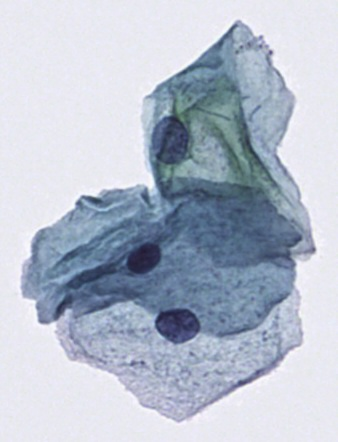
Papanicolaou-stained urine cytology from a healthy person.
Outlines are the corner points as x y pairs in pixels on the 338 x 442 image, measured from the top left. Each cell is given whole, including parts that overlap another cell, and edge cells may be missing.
- [241 21 233 23 227 33 193 64 154 88 143 99 141 106 147 162 160 197 170 207 165 221 166 232 185 237 216 267 235 271 261 265 296 264 311 259 317 252 297 185 277 155 280 141 295 109 295 97 286 88 274 67 268 45 263 39 255 37]: superficial squamous epithelial cell
- [290 221 254 188 237 183 215 183 203 177 166 177 157 182 156 191 142 185 127 189 105 189 97 195 79 198 67 215 54 225 36 232 31 242 31 255 23 267 21 291 25 297 36 301 37 317 41 322 57 325 57 335 70 359 119 375 129 360 129 347 124 336 126 332 140 337 156 336 177 345 189 344 203 337 234 339 261 327 274 313 292 304 296 294 297 269 291 251 293 227]: superficial squamous epithelial cell
- [243 187 215 187 206 183 189 185 171 204 167 215 152 221 139 233 116 245 109 257 99 264 91 265 69 278 63 286 65 311 57 321 57 337 67 357 72 361 109 371 118 377 142 406 159 411 173 421 185 421 237 387 243 387 268 375 283 362 290 351 301 346 303 327 299 317 301 298 295 285 297 267 275 229 272 211 255 193]: superficial squamous epithelial cell
In this view: 3 superficial squamous cells.